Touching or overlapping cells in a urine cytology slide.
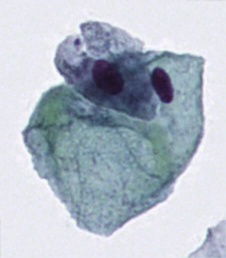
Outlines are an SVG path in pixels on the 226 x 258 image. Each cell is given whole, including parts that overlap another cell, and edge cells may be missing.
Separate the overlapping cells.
Cells identified: 2 superficial squamous cells.
1. Superficial squamous cell: d="M59 43L54 57L55 67L62 78L81 95L125 117L141 121L153 119L157 109L153 66L150 56L138 39L113 25L87 21L81 25L78 34L70 35Z"
2. Superficial squamous cell: d="M198 55H181L167 51L134 55L131 62L137 81L130 99L123 105L112 103L100 91L82 89L69 83L55 85L40 97L23 130L25 147L33 159L37 175L48 181L75 223L87 232L107 237L133 217L162 203L173 193L178 177L196 153L205 132V61Z"